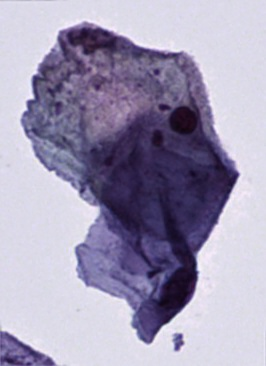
Urine cytology, liquid-based preparation, Papanicolaou stain.
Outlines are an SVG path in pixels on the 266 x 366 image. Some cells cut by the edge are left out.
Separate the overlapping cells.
In this view: 2 superficial squamous cells.
- d="M58 33L55 49L45 57L33 78V101L26 106L23 115V128L31 139L36 157L49 171L74 184L83 198L97 203L110 228L135 245L146 257L158 259L170 255L181 261L191 260L212 233L239 177V170L221 145L215 131L207 87L197 63L184 51L170 53L138 47L127 37L91 23H79Z": superficial squamous cell
- d="M165 115H152L135 120L93 145L85 154L86 180L92 195L101 204V217L89 229L75 260L81 285L103 289L118 296L131 307L133 331L141 336L147 347H151L160 331L199 296V254L224 214L240 178L236 163L224 150L198 131L182 126Z": superficial squamous cell